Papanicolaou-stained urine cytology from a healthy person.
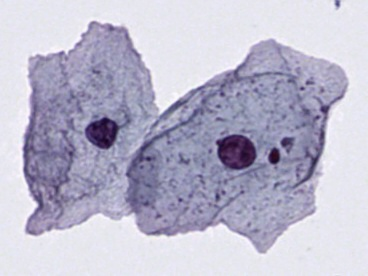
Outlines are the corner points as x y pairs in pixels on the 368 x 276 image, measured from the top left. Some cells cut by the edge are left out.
Superficial squamous cell at [121 23 103 22 90 25 82 39 68 52 39 53 31 59 30 72 34 94 24 143 25 178 36 202 36 212 26 227 28 237 38 237 58 230 74 230 95 215 119 221 161 197 156 187 157 175 162 167 161 156 152 146 160 122 160 112 154 104 154 79 127 27]
Superficial squamous cell at [344 70 334 63 286 48 275 40 264 40 253 45 237 69 220 73 200 87 186 92 160 116 158 124 146 142 138 148 128 168 128 200 138 230 146 236 176 236 206 230 220 223 246 236 257 251 270 250 285 229 311 215 316 208 314 192 322 176 328 111 348 88]
2 superficial squamous cells.